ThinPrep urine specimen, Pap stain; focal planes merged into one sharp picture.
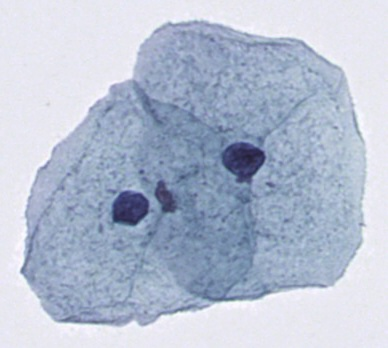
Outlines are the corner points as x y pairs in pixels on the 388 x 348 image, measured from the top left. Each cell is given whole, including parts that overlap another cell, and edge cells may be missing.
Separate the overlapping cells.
In this view: 2 superficial squamous cells.
1. Superficial squamous epithelial cell: [160 27 140 47 131 83 144 120 144 132 136 147 136 160 152 198 162 210 150 234 148 257 164 266 180 285 209 302 254 300 274 292 296 288 326 288 341 277 360 248 364 226 362 197 366 182 366 150 358 131 346 76 339 67 295 38 253 36 198 20]
2. Superficial squamous epithelial cell: [252 150 244 144 233 144 217 128 199 121 186 110 155 100 132 80 114 84 106 96 91 107 79 127 53 149 50 160 34 178 26 209 28 235 22 274 49 316 63 324 102 324 120 328 137 322 140 326 150 326 166 314 191 312 208 304 230 300 246 278 256 252 256 220 252 209]